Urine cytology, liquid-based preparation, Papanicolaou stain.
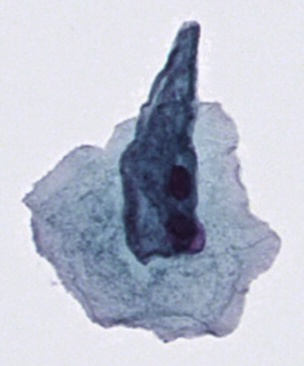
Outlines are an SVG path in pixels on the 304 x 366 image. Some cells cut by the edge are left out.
Superficial squamous epithelial cell at d="M196 17L184 20L175 32L152 92L138 119L134 136L118 165L123 228L129 245L145 263L171 255L201 252L209 246V230L199 216L202 175L196 146V122L201 99L199 42L202 22Z"
Superficial squamous epithelial cell at d="M218 104L198 103L180 113L156 115L147 121L138 123L134 139L116 155L96 146L80 145L44 175L25 197L24 205L32 211V238L37 251L54 265L65 289L79 302L87 316L105 329H148L163 343L207 335L226 337L242 319L251 283L269 268L279 253L282 241L248 206V195L240 179V163L236 156L238 134L234 122Z"
Cells identified: 2 superficial squamous cells.